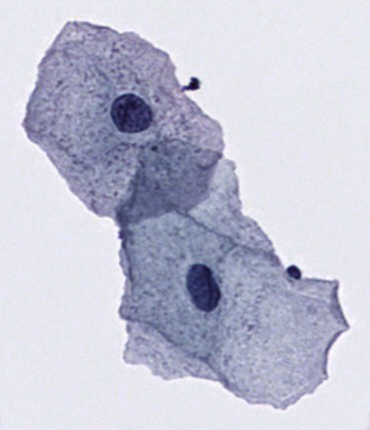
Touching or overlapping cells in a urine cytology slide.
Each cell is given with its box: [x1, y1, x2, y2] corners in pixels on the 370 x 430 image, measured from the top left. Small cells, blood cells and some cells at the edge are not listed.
Superficial squamous cells: [23, 21, 223, 225]; [115, 141, 349, 409]
Cells identified: 2 superficial squamous cells.